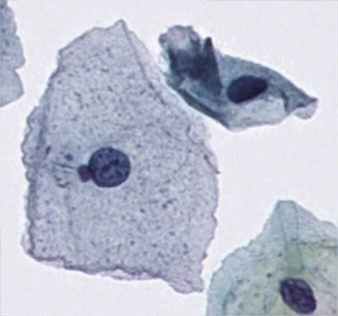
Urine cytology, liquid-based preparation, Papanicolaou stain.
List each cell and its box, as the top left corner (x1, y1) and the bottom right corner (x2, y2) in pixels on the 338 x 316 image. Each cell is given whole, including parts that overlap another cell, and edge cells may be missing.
- x1=159, y1=26, x2=317, y2=132: superficial squamous cell
- x1=21, y1=20, x2=219, y2=294: superficial squamous cell
- x1=205, y1=200, x2=337, y2=315: superficial squamous cell
3 superficial squamous cells.